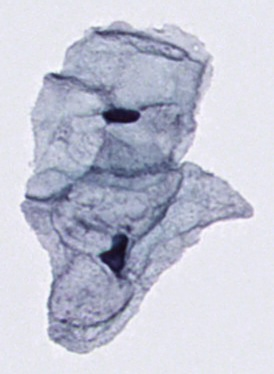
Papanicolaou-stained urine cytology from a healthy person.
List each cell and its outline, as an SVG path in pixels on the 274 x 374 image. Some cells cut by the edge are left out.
- d="M93 27L68 48L62 71L60 73H48L43 77V87L31 113L35 139V173L28 182L25 193L32 199L57 201L109 191L155 209L152 214L157 215L176 192L177 164L193 145L197 131V107L208 91L213 74L211 55L200 40L177 25L135 29L124 21H117L104 27Z": superficial squamous cell
- d="M250 202L230 184L201 169L197 163H175L152 148L131 143L115 135L109 136L93 165L73 179L57 171H40L32 176L27 183V196L21 210L51 256L53 281L47 299L49 339L74 353H91L112 342L139 311L153 283L198 242L206 228L222 221L251 218L255 210Z": superficial squamous cell
Cells identified: 2 superficial squamous cells.